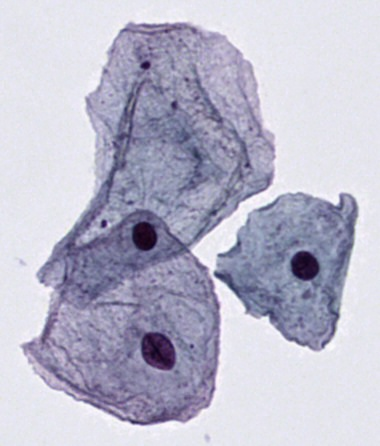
Touching or overlapping cells in a urine cytology slide.
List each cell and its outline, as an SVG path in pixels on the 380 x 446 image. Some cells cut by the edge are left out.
1. Superficial squamous cell: d="M200 23L179 21L154 26H124L115 38L102 81L87 91L85 107L95 134L96 168L93 191L81 217L64 234L37 272L42 285L54 288L66 302L79 308L92 310L110 292L146 269L187 254L234 215L242 202L273 184L274 137L260 119L251 69L235 42Z"
2. Superficial squamous cell: d="M290 193L258 208L248 216L236 237L234 247L217 258L214 272L219 280L235 292L250 315L268 318L285 338L294 344L322 351L332 341L340 319L342 293L354 247L358 205L354 199L334 205L330 201L305 193Z"
3. Superficial squamous cell: d="M142 211L131 215L77 252L70 261L63 281L50 299L43 331L36 339L25 342L22 351L35 372L49 386L78 401L94 405L114 418L134 425H157L166 421L186 423L204 411L214 397L222 348L220 302L208 267L176 240L157 216Z"
Cells identified: 3 superficial squamous cells.